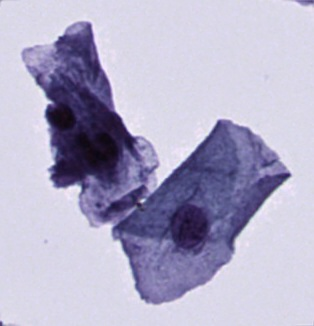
Touching or overlapping cells in a urine cytology slide.
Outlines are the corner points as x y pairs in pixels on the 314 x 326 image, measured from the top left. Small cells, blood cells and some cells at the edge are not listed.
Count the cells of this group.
2 superficial squamous cells.
- [78 21 64 30 53 45 37 45 24 50 23 62 51 100 44 112 53 154 53 163 47 173 50 181 61 189 81 183 82 209 89 221 94 224 113 223 138 206 155 187 157 162 155 156 147 160 140 159 130 149 129 135 123 121 113 109 111 87 97 58 91 24]: superficial squamous epithelial cell
- [251 129 227 119 220 120 188 160 176 168 158 190 129 217 113 227 113 235 122 245 130 263 137 293 145 302 154 305 171 303 189 290 208 282 231 259 237 236 257 209 288 179 287 167]: superficial squamous epithelial cell